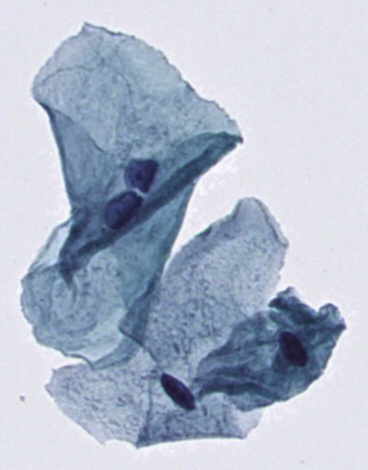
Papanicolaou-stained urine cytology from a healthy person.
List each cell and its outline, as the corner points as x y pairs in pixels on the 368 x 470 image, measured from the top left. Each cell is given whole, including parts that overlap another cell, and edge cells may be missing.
1. Superficial squamous epithelial cell: [88 25 60 45 51 60 41 68 32 86 34 98 46 109 50 119 72 215 68 223 53 231 50 241 44 245 30 271 23 276 20 307 34 327 36 341 42 346 57 349 76 359 103 361 116 355 127 341 141 342 154 306 164 265 180 233 192 189 211 166 241 144 242 137 237 125 229 120 225 112 214 101 199 98 160 51 130 35]
2. Superficial squamous epithelial cell: [253 199 242 212 232 213 216 221 174 255 162 277 126 311 122 321 124 337 113 352 92 363 69 363 52 375 46 387 47 393 68 417 84 427 90 435 103 443 121 440 136 447 195 439 242 439 260 423 260 413 264 407 300 394 323 374 334 346 344 331 344 321 331 305 301 325 291 323 266 309 267 302 278 285 278 275 288 251 288 243 268 209]
3. Superficial squamous epithelial cell: [340 311 332 305 325 305 314 311 300 300 295 290 287 288 273 298 267 309 237 323 225 342 204 357 192 381 193 389 198 395 218 397 230 406 245 411 260 411 272 403 286 401 306 391 326 371 334 347 345 331 346 324]
3 superficial squamous cells.